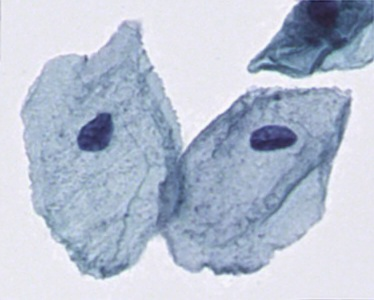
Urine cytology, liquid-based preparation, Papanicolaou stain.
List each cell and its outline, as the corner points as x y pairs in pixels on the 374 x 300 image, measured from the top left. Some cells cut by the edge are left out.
1. Superficial squamous epithelial cell: [137 20 123 22 111 40 97 53 89 56 65 54 48 61 29 88 21 110 23 140 29 158 33 210 46 222 52 236 67 250 78 269 85 275 106 280 135 265 149 242 176 221 187 206 187 172 183 162 181 127 165 94 161 78 145 54 143 29]
2. Superficial squamous epithelial cell: [349 90 256 86 249 88 222 115 203 128 191 140 185 153 169 164 157 196 157 223 173 262 191 272 209 268 222 276 251 274 262 269 277 250 291 245 317 224 325 214 325 197 333 160 351 114]
In this view: 2 superficial squamous cells.